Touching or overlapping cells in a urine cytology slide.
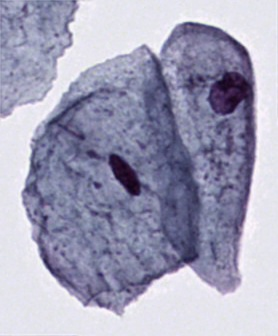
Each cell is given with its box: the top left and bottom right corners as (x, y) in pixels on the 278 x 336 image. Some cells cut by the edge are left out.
- (141, 22), (259, 294): superficial squamous cell
- (21, 46), (201, 314): superficial squamous cell
2 superficial squamous cells.